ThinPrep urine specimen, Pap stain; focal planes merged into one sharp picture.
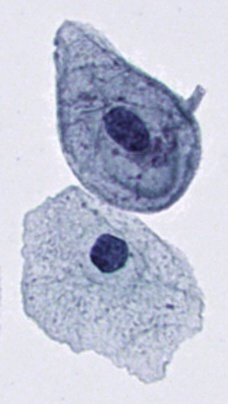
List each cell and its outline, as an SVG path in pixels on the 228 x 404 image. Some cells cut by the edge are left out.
1. Superficial squamous epithelial cell: d="M64 22L54 36L56 130L64 158L84 188L110 206L136 214H155L172 206L192 182L201 162L202 134L195 120L194 108L202 97V91L198 90L189 100L181 99L176 92L127 63L96 28L82 22Z"
2. Superficial squamous epithelial cell: d="M69 186L52 198H46L23 218L24 268L20 289L24 311L41 327L43 333L55 341L66 344L76 352L96 350L147 384H155L166 376L168 362L178 346L201 331L204 324V297L198 288L194 272L178 248L164 242L147 227L134 206L128 188L114 182H102L86 190L80 186Z"
2 superficial squamous cells.